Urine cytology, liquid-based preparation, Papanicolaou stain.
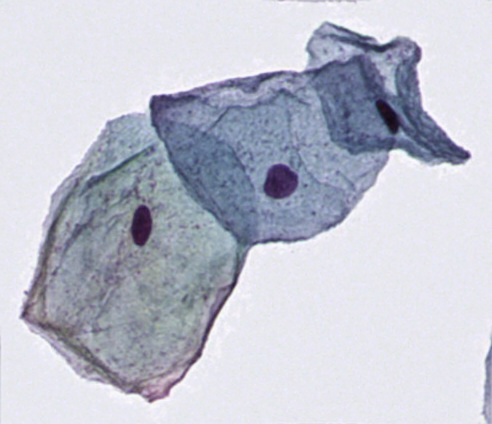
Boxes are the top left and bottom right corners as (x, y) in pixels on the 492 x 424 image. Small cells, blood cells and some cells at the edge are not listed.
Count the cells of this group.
Cells identified: 3 superficial squamous cells.
Superficial squamous cell at (306, 22), (470, 166)
Superficial squamous cell at (148, 62), (400, 246)
Superficial squamous cell at (20, 112), (264, 402)